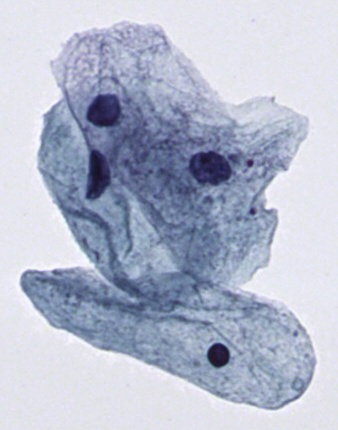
Touching or overlapping cells in a urine cytology slide.
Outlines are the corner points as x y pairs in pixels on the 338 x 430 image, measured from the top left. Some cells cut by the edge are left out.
1. Superficial squamous epithelial cell: [73 35 54 62 53 73 63 89 65 104 83 135 91 157 105 170 109 179 133 201 136 211 152 227 180 273 202 287 237 289 246 284 254 272 266 266 271 259 271 241 279 219 277 213 267 207 265 193 269 183 291 165 296 151 309 132 308 120 270 97 253 97 238 105 223 103 194 64 174 47 165 31 157 25 139 25 123 21 109 29 91 29]
2. Superficial squamous epithelial cell: [82 71 49 104 38 126 37 150 44 182 85 254 105 279 117 290 144 306 161 310 172 308 222 279 245 252 249 244 249 226 257 196 257 158 248 137 231 115 182 87 157 77 138 76 126 71]
3. Superficial squamous epithelial cell: [20 277 20 285 28 298 53 326 85 339 98 349 118 351 136 357 148 365 186 379 221 399 276 411 298 400 313 379 316 362 313 343 305 327 283 303 262 299 253 293 203 283 178 269 130 277 118 270 101 275 90 267 63 267 54 271 29 269]
Cells identified: 3 superficial squamous cells.